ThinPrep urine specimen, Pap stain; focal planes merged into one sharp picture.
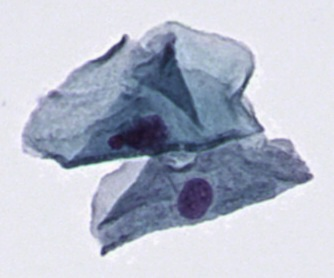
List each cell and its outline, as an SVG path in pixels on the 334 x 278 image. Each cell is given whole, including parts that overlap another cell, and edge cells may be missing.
- d="M255 49L242 41L194 31L173 22H166L134 39L125 35L106 54L73 70L39 101L24 130L23 151L31 157L58 162L64 170H74L114 160L150 158L167 151L199 153L261 134L266 129L254 115L253 105L246 96L255 72Z": superficial squamous cell
- d="M313 173L290 138L265 139L259 132L244 127L221 133L203 142L189 139L173 141L157 148L149 159L127 161L101 179L92 201L93 218L89 230L100 242L105 258L110 252L151 234L213 220L284 194L310 181Z": superficial squamous cell
Cells identified: 2 superficial squamous cells.